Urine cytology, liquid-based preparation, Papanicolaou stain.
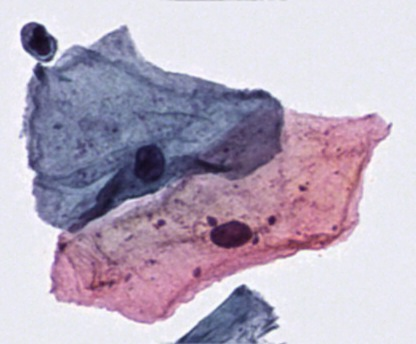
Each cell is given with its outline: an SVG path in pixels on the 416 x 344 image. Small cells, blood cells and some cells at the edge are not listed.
Superficial squamous epithelial cell at d="M283 106L263 90H232L216 82L164 72L138 54L128 28L120 26L92 46H74L56 63L37 64L34 67L26 89L22 134L26 140L28 164L36 174L34 195L40 218L62 230H75L127 198L160 190L181 176L219 174L228 180L240 179L279 153L284 136Z"
Superficial squamous epithelial cell at d="M392 129L378 114L358 118H329L292 112L276 104H269L238 122L201 154L183 160L176 176L158 192L138 191L131 174L124 170L107 181L96 192L94 200L58 234L50 265V292L53 298L62 304L99 308L115 312L139 324H155L171 317L179 307L193 301L204 288L256 266L291 257L298 252L322 250L349 239L360 224L364 171L373 152Z"
Superficial squamous epithelial cell at d="M279 320L276 310L250 286H238L213 313L186 333L181 342L258 343L278 330Z"
Cells identified: 3 superficial squamous cells.